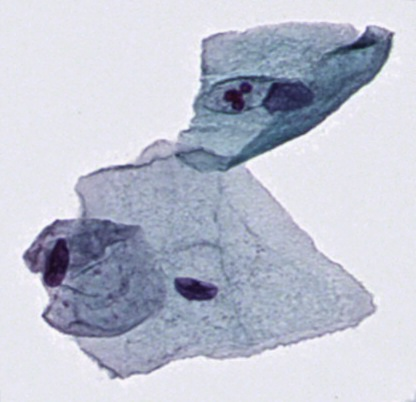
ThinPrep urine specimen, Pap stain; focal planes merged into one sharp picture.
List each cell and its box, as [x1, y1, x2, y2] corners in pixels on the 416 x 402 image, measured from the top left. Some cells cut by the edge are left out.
1. Superficial squamous epithelial cell: [174, 23, 394, 171]
2. Superficial squamous epithelial cell: [44, 141, 376, 379]
3. Superficial squamous epithelial cell: [22, 216, 167, 340]
Cells identified: 3 superficial squamous cells.